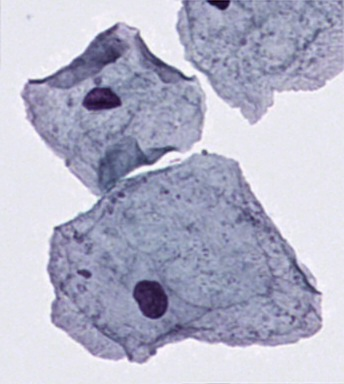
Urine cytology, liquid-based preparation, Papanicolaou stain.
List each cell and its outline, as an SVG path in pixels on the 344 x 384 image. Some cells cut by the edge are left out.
Superficial squamous epithelial cell at d="M124 22L116 23L97 35L76 60L49 78L30 80L22 87V101L28 122L34 126L48 148L64 160L72 174L99 196H106L126 175L144 164L158 162L167 152H184L190 149L202 136L206 115V94L201 84L156 58L147 49L137 29Z"
Superficial squamous epithelial cell at d="M236 160L210 152H198L176 164L132 176L115 185L90 209L69 222L56 226L50 238L46 265L50 282L56 290L50 309L53 325L82 344L94 356L108 360L124 358L136 364L146 363L162 346L188 338L208 344L242 348L288 346L315 335L322 326V294L316 276L298 260L291 246L264 212Z"
Cells identified: 2 superficial squamous cells.